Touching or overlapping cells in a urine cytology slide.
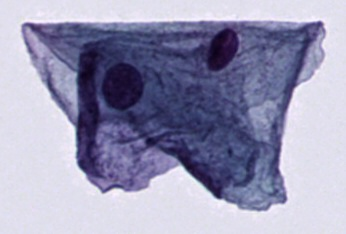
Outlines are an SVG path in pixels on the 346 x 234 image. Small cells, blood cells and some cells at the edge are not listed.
Superficial squamous cell at d="M291 199V192L281 170L287 107L293 90L314 78L323 64L326 30L324 21H64L33 26L42 44L50 48L68 70L82 75L86 84L112 100L142 133L174 154L179 163L204 182L211 192L253 212H270Z"
Superficial squamous cell at d="M24 23L21 31L29 57L55 101L77 128V161L83 173L97 189L143 191L149 187L152 178L179 165L195 149H203L223 167L243 159L247 150V134L241 110L236 102L210 80L195 57L164 44L157 38L149 23Z"
Cells identified: 2 superficial squamous cells.